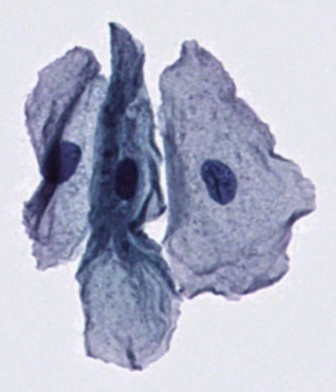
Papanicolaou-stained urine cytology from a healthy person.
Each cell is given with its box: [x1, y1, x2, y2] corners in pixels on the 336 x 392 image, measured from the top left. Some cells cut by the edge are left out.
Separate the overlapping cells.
In this view: 4 superficial squamous cells.
Superficial squamous cells: [91, 20, 168, 236]; [23, 45, 121, 268]; [156, 40, 316, 300]; [76, 222, 182, 370]